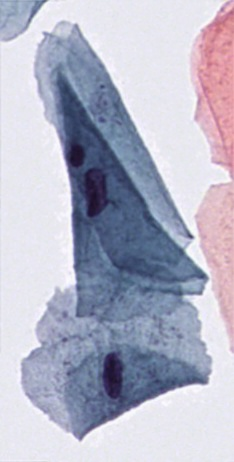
ThinPrep urine specimen, Pap stain; focal planes merged into one sharp picture.
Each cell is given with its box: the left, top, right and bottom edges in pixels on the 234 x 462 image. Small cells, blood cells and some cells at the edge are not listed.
Superficial squamous cells: left=33, top=21, right=209, bottom=323; left=21, top=255, right=214, bottom=442
Cells identified: 2 superficial squamous cells.